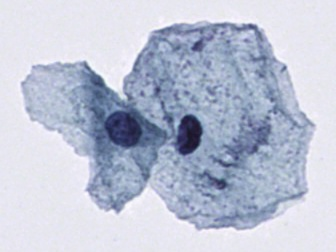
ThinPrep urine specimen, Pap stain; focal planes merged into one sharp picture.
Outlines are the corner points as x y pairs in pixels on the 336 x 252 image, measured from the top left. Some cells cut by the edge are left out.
1. Superficial squamous epithelial cell: [158 29 150 34 147 44 124 78 122 92 140 122 136 155 145 168 148 183 159 193 170 211 200 230 248 230 305 198 308 194 306 156 314 135 314 124 298 106 288 69 272 52 272 46 261 28 251 22 189 22]
2. Superficial squamous epithelial cell: [38 64 22 82 24 106 28 116 44 127 59 132 74 150 91 160 86 192 94 203 110 212 122 210 144 190 154 168 158 150 166 140 166 134 109 87 86 63]
In this view: 2 superficial squamous cells.